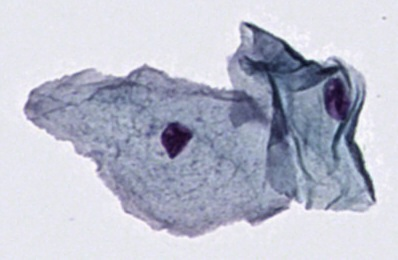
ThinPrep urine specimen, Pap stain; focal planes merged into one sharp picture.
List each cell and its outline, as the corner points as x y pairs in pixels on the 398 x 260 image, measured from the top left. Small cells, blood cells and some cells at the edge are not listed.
1. Superficial squamous cell: [242 21 239 26 241 45 227 60 227 72 238 105 244 108 257 108 267 94 272 94 276 98 277 110 271 122 271 138 267 148 267 170 270 180 307 210 367 212 376 204 377 196 363 150 355 138 357 118 367 94 365 76 338 58 327 62 308 60 275 34 251 22]
2. Superficial squamous cell: [25 103 25 115 31 122 57 139 71 143 78 155 95 160 98 164 100 179 118 198 125 212 155 230 163 230 175 236 203 236 215 228 241 220 259 224 287 209 294 202 299 185 297 153 291 127 277 92 255 94 237 88 211 88 192 80 169 77 153 67 141 66 125 78 105 76 97 70 85 70 37 86]
In this view: 2 superficial squamous cells.